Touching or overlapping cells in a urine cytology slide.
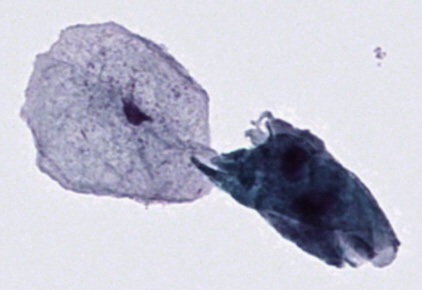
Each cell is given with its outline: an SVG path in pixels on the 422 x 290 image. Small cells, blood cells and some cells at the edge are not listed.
1. Superficial squamous cell: d="M64 30L53 47L36 58L25 92V104L21 109L23 120L33 132L37 147V165L42 172L69 191L108 197H129L145 205L187 203L211 191L215 183V154L209 147V99L205 89L194 82L182 64L176 62L159 44L130 33L116 23L72 25Z"
2. Superficial squamous cell: d="M194 159L237 204L256 214L267 213L277 218L295 217L311 208L332 202L339 192L336 163L322 140L269 115L262 116L248 126L249 148L223 156L213 154Z"
3. Superficial squamous cell: d="M257 149V159L263 173L257 209L283 237L333 267H359L364 263L375 267H387L394 262L399 253V240L375 197L358 177L332 158L320 140L305 131L286 129Z"
3 superficial squamous cells.